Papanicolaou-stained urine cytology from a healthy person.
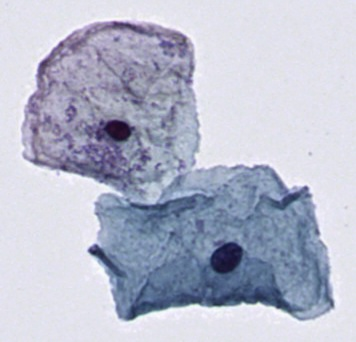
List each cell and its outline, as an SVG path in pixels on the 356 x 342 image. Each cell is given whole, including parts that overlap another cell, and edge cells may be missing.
1. Superficial squamous epithelial cell: d="M70 33L38 65V88L26 104L22 125L25 158L34 165L96 179L118 191L128 201L140 205H157L182 196L186 191V178L194 171L200 147V126L192 90L194 48L189 38L180 31L168 27L130 21H103Z"
2. Superficial squamous epithelial cell: d="M310 192L304 187L289 189L270 166L220 165L194 169L182 174L169 184L164 197L152 205L127 201L114 193H103L94 203V212L100 221V233L95 244L90 247V254L108 274L116 313L122 321L144 313L185 305H268L286 311L295 319L309 321L326 314L334 307L330 285V259L318 232L316 208Z"
2 superficial squamous cells.